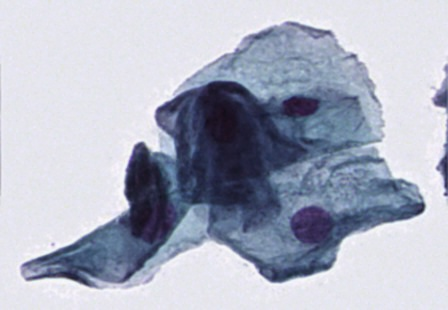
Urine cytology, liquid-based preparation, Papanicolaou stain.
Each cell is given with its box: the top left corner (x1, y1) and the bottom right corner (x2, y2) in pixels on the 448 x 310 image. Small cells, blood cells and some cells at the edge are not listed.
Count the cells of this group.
Cells identified: 4 superficial squamous cells.
- x1=160, y1=21, x2=385, y2=186: superficial squamous epithelial cell
- x1=155, y1=81, x2=306, y2=232: superficial squamous epithelial cell
- x1=208, y1=98, x2=425, y2=283: superficial squamous epithelial cell
- x1=20, y1=143, x2=213, y2=289: superficial squamous epithelial cell